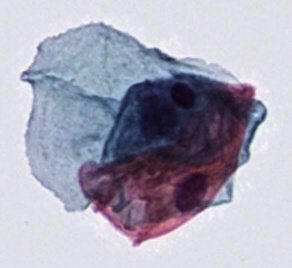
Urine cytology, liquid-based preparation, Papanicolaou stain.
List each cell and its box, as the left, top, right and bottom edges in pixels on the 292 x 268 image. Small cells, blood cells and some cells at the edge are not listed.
Superficial squamous cells: left=21, top=24, right=253, bottom=214; left=102, top=70, right=266, bottom=231; left=78, top=83, right=255, bottom=249
3 superficial squamous cells.